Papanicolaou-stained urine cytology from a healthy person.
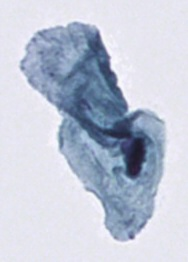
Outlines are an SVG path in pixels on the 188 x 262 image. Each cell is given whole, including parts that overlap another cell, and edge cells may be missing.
1. Superficial squamous epithelial cell: d="M35 32L26 43V56L21 65L23 78L91 137L115 151L130 146L135 134L127 98L116 83L117 72L111 63L110 52L100 29L92 22L79 20Z"
2. Superficial squamous epithelial cell: d="M147 109H136L114 121H98L93 117H66L58 131L60 150L74 173L102 201L106 229L118 241L134 239L148 223L154 211L156 191L164 174L166 125L161 118Z"
2 superficial squamous cells.